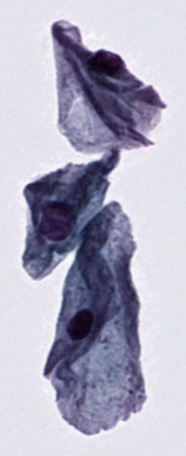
ThinPrep urine specimen, Pap stain; focal planes merged into one sharp picture.
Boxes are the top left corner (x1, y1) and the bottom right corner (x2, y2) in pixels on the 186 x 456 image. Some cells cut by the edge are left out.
Superficial squamous cells: x1=51, y1=20, x2=165, y2=154; x1=21, y1=150, x2=119, y2=280; x1=44, y1=200, x2=147, y2=436
3 superficial squamous cells.